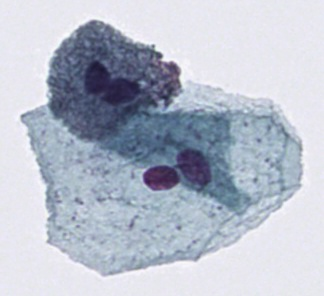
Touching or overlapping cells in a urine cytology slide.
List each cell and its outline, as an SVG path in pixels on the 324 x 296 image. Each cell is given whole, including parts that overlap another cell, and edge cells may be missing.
- d="M90 20L72 32L60 44L50 60L46 81L48 110L80 139L104 146L123 156L138 158L146 146L158 137L160 123L172 111L182 90L180 70L150 45L134 42L102 21Z": superficial squamous cell
- d="M298 132L292 128L278 106L268 98L229 94L200 84L186 86L176 106L163 111L113 106L84 96H57L50 98L48 106L22 115L23 125L30 136L32 150L46 186V238L65 255L102 276H115L121 272L144 270L170 262L199 260L214 250L234 244L246 232L258 228L297 192L302 183V142Z": superficial squamous cell
Cells identified: 2 superficial squamous cells.